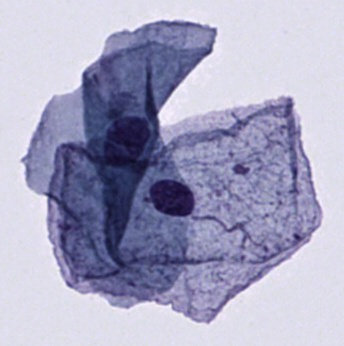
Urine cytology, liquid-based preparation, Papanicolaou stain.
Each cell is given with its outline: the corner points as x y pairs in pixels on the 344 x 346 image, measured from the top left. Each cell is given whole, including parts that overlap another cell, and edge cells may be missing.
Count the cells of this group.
In this view: 2 superficial squamous cells.
1. Superficial squamous epithelial cell: [215 28 182 21 159 20 150 22 132 33 123 30 116 32 109 39 101 59 86 71 79 86 72 90 57 91 49 100 38 119 29 154 22 159 23 166 29 172 32 192 53 202 60 213 61 247 67 265 79 278 93 285 99 297 118 309 136 308 161 295 178 280 187 266 190 190 161 140 157 121 161 119 161 108 179 82 214 51 213 44 217 32]
2. Superficial squamous epithelial cell: [294 98 273 97 261 104 249 103 225 108 165 126 124 128 101 137 59 144 55 150 50 188 49 236 55 247 57 263 73 291 98 293 106 297 113 307 122 310 137 308 144 303 164 304 198 324 209 325 235 297 275 271 307 245 321 227 324 215 312 177 312 161 301 142 302 117 294 107]